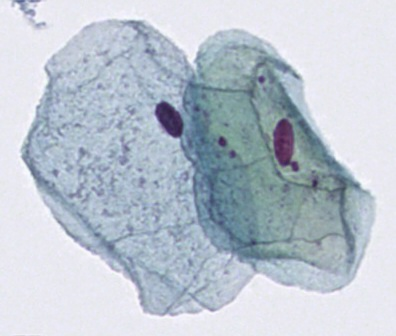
Urine cytology, liquid-based preparation, Papanicolaou stain.
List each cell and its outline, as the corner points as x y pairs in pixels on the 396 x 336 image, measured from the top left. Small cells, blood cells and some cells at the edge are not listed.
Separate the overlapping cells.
2 superficial squamous cells.
- [216 32 206 38 196 52 194 74 180 101 180 144 194 164 192 194 198 223 215 247 270 280 311 292 336 292 352 282 362 262 376 217 374 197 357 183 349 169 334 158 310 116 304 97 304 83 299 73 268 42 245 30 231 28]: superficial squamous epithelial cell
- [87 25 47 61 48 86 40 98 36 116 20 155 32 172 38 192 66 234 131 280 138 291 140 306 146 314 177 316 195 314 200 310 217 310 231 302 255 274 260 256 260 198 268 196 280 200 286 193 286 182 278 170 272 146 258 120 256 107 243 90 216 88 201 80 180 48 148 23 139 20 107 20]: superficial squamous epithelial cell